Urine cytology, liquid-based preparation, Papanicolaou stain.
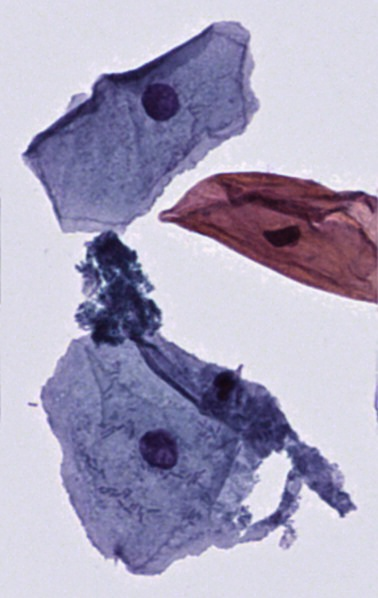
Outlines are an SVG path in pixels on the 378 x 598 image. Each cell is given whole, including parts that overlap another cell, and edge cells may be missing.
- d="M247 29L231 21L215 23L185 44L145 66L127 73L101 75L94 84L91 95H77L61 119L34 138L23 155V161L47 191V197L63 231L95 233L105 229L123 228L149 212L166 185L177 174L191 170L211 149L245 131L259 107V101L249 83L255 65L249 48L251 38Z": superficial squamous epithelial cell
- d="M157 215L160 222L179 225L189 232L213 238L233 252L307 287L365 303H373L377 297V200L373 195L363 191H335L309 179L282 177L270 173H219L197 181L177 205Z": superficial squamous epithelial cell
- d="M77 336L49 374L42 389V401L54 437L61 448L62 479L85 534L106 557L124 563L134 574L158 576L188 557L220 551L234 545L240 530L251 521L248 500L257 483L260 469L273 455L285 450L293 441L292 423L276 394L256 386L238 373L213 361L190 355L161 331H146L135 327L107 328L96 334Z": superficial squamous epithelial cell
3 superficial squamous cells.